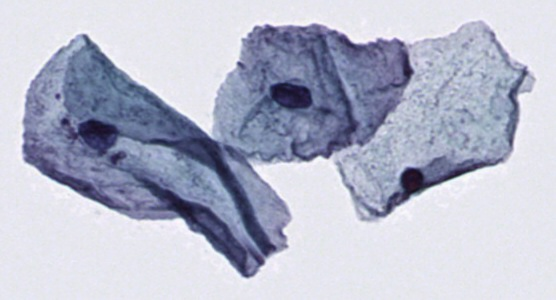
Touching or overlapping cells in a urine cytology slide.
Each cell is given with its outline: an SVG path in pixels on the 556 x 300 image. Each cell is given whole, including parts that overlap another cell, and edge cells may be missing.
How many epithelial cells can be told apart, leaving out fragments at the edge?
In this view: 3 superficial squamous cells.
- d="M212 134L229 152L256 164L307 162L312 158H329L346 146L360 144L375 133L402 97L410 76L408 45L392 38L368 44H355L336 30H330L322 24L258 25L244 38L240 60L216 96Z": superficial squamous epithelial cell
- d="M484 23L470 22L450 36L422 40L406 47L400 56L392 59L379 74L362 83L351 95L350 109L329 134L322 156L330 158L336 166L361 221L378 222L412 196L442 180L502 164L510 158L520 118L518 95L533 87L534 78L524 64L508 56L492 30Z": superficial squamous epithelial cell
- d="M59 49L33 79L26 95L22 155L30 166L38 168L42 174L78 194L136 220L181 218L190 229L206 237L245 278L256 276L265 259L288 248V238L284 231L292 218L290 209L271 186L260 178L243 153L216 143L192 120L164 103L148 88L135 83L109 61L90 36L80 34Z": superficial squamous epithelial cell